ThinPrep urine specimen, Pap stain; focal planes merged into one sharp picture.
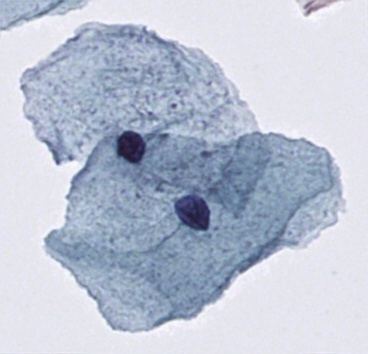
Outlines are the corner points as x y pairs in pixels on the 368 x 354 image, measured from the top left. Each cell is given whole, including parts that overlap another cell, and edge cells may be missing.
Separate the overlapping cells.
In this view: 2 superficial squamous cells.
- [22 74 25 117 33 126 37 140 48 147 57 164 75 161 86 169 121 178 144 190 172 186 179 191 197 194 211 205 226 208 235 219 241 219 245 214 250 199 262 180 272 148 258 128 241 90 234 86 213 59 206 57 197 48 156 35 138 25 113 27 92 24 80 28 58 52]: superficial squamous epithelial cell
- [44 247 47 254 62 263 88 291 111 328 118 331 152 331 170 321 187 321 195 318 206 305 218 301 238 276 282 248 304 248 326 228 334 225 346 204 342 193 340 169 324 148 305 139 294 139 276 133 255 132 246 134 231 144 208 145 193 137 163 131 126 131 99 143 86 164 74 176 66 200 66 223 49 232 44 239]: superficial squamous epithelial cell